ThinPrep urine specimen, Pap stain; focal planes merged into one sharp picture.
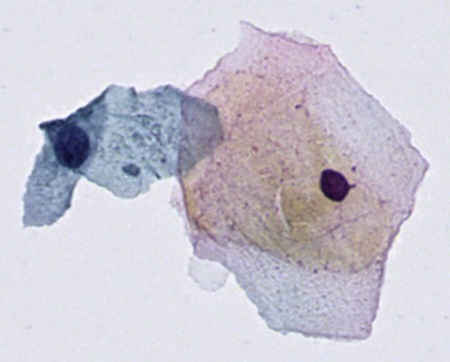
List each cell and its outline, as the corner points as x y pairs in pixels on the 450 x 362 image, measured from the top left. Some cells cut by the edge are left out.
1. Superficial squamous epithelial cell: [39 125 40 132 47 137 48 145 62 164 121 199 134 199 148 190 155 181 175 175 179 177 215 153 223 137 223 120 213 105 203 98 184 93 173 85 163 85 146 91 109 85 95 101 81 107 71 117 45 121]
2. Superficial squamous epithelial cell: [100 97 67 119 43 121 39 126 47 140 38 153 23 198 23 225 39 227 53 224 71 205 73 191 85 171 107 120 107 110]
3. Superficial squamous epithelial cell: [245 21 239 27 241 37 238 47 221 57 212 69 188 87 181 97 179 131 175 141 175 176 179 185 179 206 185 217 193 252 199 259 225 265 246 290 259 315 273 331 299 333 307 337 334 341 365 341 371 337 373 320 379 309 379 296 389 249 402 223 413 213 416 189 429 169 428 163 412 145 411 136 405 127 357 84 337 61 330 46 301 33 269 33]
Cells identified: 3 superficial squamous cells.